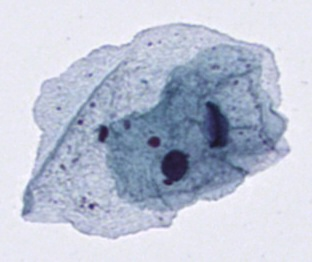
Papanicolaou-stained urine cytology from a healthy person.
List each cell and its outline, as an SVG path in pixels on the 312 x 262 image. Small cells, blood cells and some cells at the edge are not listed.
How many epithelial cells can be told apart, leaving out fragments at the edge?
Cells identified: 2 superficial squamous cells.
- d="M260 52L220 42L174 71L167 82L162 100L155 107L140 114L114 120L108 125L109 175L113 187L127 205L141 213L165 214L188 210L229 195L264 168L269 154L278 145L288 124L285 126L280 108L262 85L263 56Z": superficial squamous epithelial cell
- d="M269 49L258 43L234 40L202 25L172 23L143 29L122 47L102 46L77 60L66 73L44 81L40 87V97L32 109L36 125L42 129V139L38 145L30 183L22 197L23 219L32 223H66L87 235L123 237L148 227L169 225L182 207L204 199L210 201L224 197L234 191L247 176L260 173L281 160L290 149L282 137L288 127V120L278 111L282 101L280 71Z": superficial squamous epithelial cell